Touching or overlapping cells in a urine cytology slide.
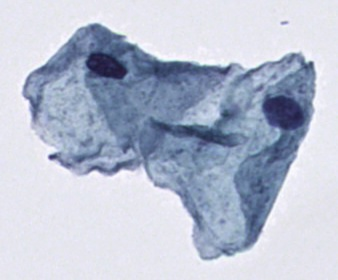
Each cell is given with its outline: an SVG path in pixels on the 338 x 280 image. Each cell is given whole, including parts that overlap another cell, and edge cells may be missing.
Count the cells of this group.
2 superficial squamous cells.
Superficial squamous epithelial cell at d="M23 94L31 104L32 128L39 138L54 149V157L58 163L75 174L99 172L112 176L117 172L136 170L161 150L164 140L175 125L189 119L202 107L219 102L243 70L237 64L201 66L192 62H161L139 50L125 37L100 24H89L78 29L51 60L27 76Z"
Superficial squamous epithelial cell at d="M301 54H289L281 60L235 73L219 98L217 122L212 126L147 118L135 130V144L142 154L147 176L152 183L174 191L183 200L185 209L193 220V246L198 255L207 262L219 256L243 253L253 246L264 228L287 172L309 130L313 117L317 72L311 62Z"